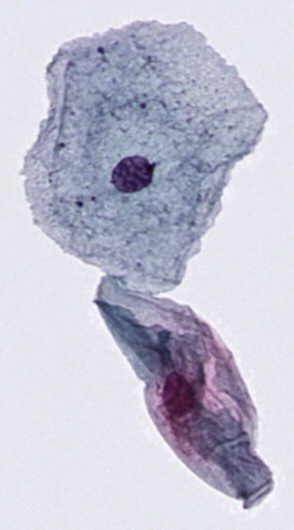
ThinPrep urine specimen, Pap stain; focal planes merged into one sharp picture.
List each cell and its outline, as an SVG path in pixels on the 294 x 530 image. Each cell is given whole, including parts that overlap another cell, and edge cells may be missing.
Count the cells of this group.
2 superficial squamous cells.
- d="M135 21L121 29H109L91 37L73 39L60 46L45 69L49 112L39 125L37 140L25 156L21 173L25 179V195L31 203L35 225L63 251L93 267H99L105 275L119 280L131 292L158 295L168 292L183 281L188 261L201 249V237L211 229L218 217L221 193L229 181L233 165L252 152L263 135L269 115L234 66L229 65L211 48L200 32L186 23Z": superficial squamous cell
- d="M106 276L98 285L93 304L115 337L124 360L143 383V404L150 421L173 455L188 470L215 490L242 501L245 510L258 508L275 488V477L267 462L258 455L261 434L258 407L243 380L238 362L219 331L188 304H175L170 298L152 296L147 289L134 287L115 276Z": superficial squamous cell